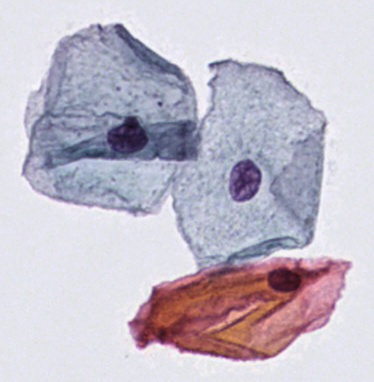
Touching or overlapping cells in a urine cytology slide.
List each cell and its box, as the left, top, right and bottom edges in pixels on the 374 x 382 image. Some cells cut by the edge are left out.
1. Superficial squamous epithelial cell: left=23, top=23, right=203, bottom=217
2. Superficial squamous epithelial cell: left=173, top=59, right=326, bottom=273
3. Superficial squamous epithelial cell: left=130, top=256, right=352, bottom=360
In this view: 3 superficial squamous cells.